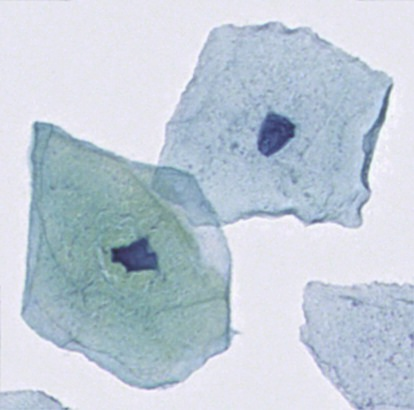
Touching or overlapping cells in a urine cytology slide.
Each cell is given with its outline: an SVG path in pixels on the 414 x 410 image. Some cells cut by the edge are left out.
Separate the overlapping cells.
Cells identified: 2 superficial squamous cells.
Superficial squamous cell at d="M214 28L200 53L193 79L166 125L165 142L159 165L155 169L157 192L181 212L187 223L197 227L228 225L253 217L273 219L283 215H294L307 225L337 223L350 229L361 227V208L371 194L367 175L393 87L391 77L369 69L361 59L323 41L308 27L289 29L277 21L261 25H223Z"
Superficial squamous cell at d="M36 122L31 133L29 151L32 196L22 317L29 327L43 338L69 351L83 353L95 365L135 388L164 389L185 380L206 360L217 353H223L233 339V261L215 209L196 180L181 169L127 160L92 143L75 139L51 123Z"